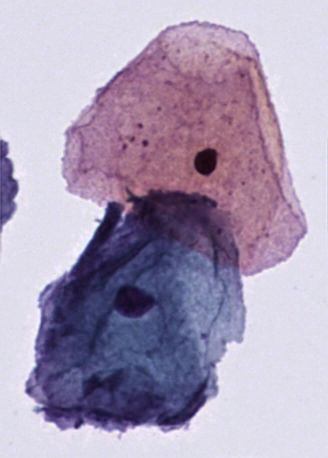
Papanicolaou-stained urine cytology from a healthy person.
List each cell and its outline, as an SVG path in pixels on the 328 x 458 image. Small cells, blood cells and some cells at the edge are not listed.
Superficial squamous cell at d="M170 25L151 40L124 69L99 88L90 104L70 125L64 135V181L72 194L103 205L128 204L129 212L140 225L162 233L177 247H190L200 251L218 270L240 275H257L289 258L308 230L304 209L294 189L280 122L270 97L260 56L252 41L242 31L206 21Z"
Superficial squamous cell at d="M207 198L182 193H156L127 209L119 203L110 204L89 246L72 269L44 289L40 295L42 325L36 340V365L26 383V392L40 405L41 414L45 419L63 429L93 425L105 431H127L140 425H156L164 431H177L185 428L194 413L217 395L216 363L224 357L230 343L243 339L246 330V309L242 298V281L232 227L227 216Z"
2 superficial squamous cells.